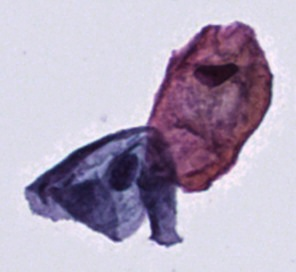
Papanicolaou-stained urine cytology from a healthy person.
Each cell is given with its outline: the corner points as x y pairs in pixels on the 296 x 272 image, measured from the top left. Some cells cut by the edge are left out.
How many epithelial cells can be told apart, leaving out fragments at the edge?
In this view: 2 superficial squamous cells.
- [250 25 244 22 232 22 224 26 209 24 194 34 187 45 172 53 166 76 152 102 152 112 148 118 146 168 141 182 146 195 164 186 176 186 186 192 204 192 235 165 241 146 252 136 268 112 272 100 272 70]: superficial squamous cell
- [176 160 164 136 154 128 126 128 108 134 72 153 27 187 24 196 32 212 50 220 76 220 116 242 132 236 147 220 150 223 152 240 157 244 173 246 180 240 176 232]: superficial squamous cell